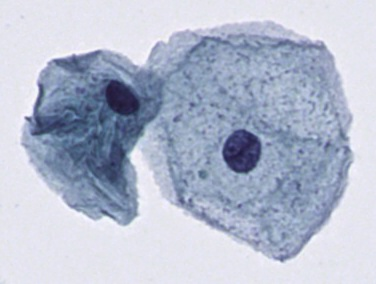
ThinPrep urine specimen, Pap stain; focal planes merged into one sharp picture.
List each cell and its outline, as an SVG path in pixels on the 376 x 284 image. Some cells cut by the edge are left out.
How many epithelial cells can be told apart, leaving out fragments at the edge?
2 superficial squamous cells.
1. Superficial squamous cell: d="M175 32L166 42H160L152 48L145 66L138 70L133 83L136 117L142 126L140 150L163 196L171 204L212 229L220 230L274 260L285 262L299 253L307 241L324 227L348 186V169L354 157L348 144L352 115L334 58L320 41L304 38L272 22L222 24L215 28Z"
2. Superficial squamous cell: d="M47 63L38 77L40 92L34 111L22 127V144L28 152L29 160L44 182L78 212L94 220L110 218L118 224H130L138 212V175L130 154L144 128L151 123L162 106L163 80L152 70L138 68L126 56L112 50L74 54Z"